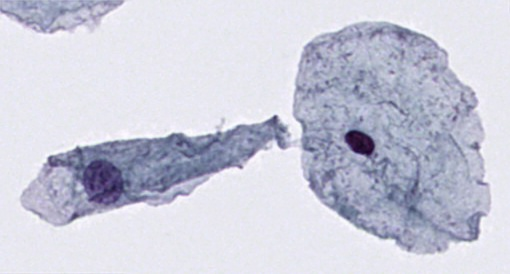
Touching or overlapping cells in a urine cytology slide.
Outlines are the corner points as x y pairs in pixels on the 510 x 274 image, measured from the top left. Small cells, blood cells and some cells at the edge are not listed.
Superficial squamous cell at [306 44 295 79 293 115 303 128 303 175 320 201 361 231 390 239 410 253 436 255 447 251 453 243 469 243 475 240 481 231 481 220 491 207 491 189 485 181 485 165 481 156 485 133 477 113 477 96 449 69 449 58 443 49 421 33 383 21 353 23 339 31 323 33]
Superficial squamous cell at [287 129 280 118 275 117 256 125 242 125 219 135 189 137 178 133 165 139 109 141 76 147 47 157 39 175 19 200 27 211 39 215 42 220 56 227 64 227 79 217 133 203 169 204 189 196 215 173 229 167 243 166 254 154 271 143 286 143]
2 superficial squamous cells.